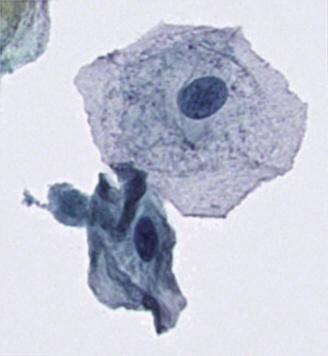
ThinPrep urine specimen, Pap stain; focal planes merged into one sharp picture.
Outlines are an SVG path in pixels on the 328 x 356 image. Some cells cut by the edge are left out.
- d="M76 74V88L84 99L92 137L107 165L120 178L142 177L153 194L171 203L184 216L224 218L260 184L286 174L293 166L304 138L308 116L305 104L291 91L285 77L250 48L244 33L238 27L180 26L161 22L132 45L97 58Z": superficial squamous epithelial cell
- d="M105 170L100 174L96 192L92 196V212L86 230L88 285L97 299L109 308L144 310L150 313L154 319L156 332L166 334L173 329L186 308V297L177 284L172 268L177 236L168 222L162 198L150 190L145 173L129 164L114 168V172Z": superficial squamous epithelial cell
Cells identified: 2 superficial squamous cells.